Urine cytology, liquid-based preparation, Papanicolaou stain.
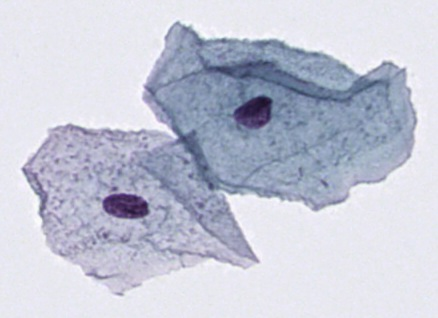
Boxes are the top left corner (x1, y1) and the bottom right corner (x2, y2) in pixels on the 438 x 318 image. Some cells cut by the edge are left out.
Superficial squamous cells: x1=143, y1=23, x2=417, y2=211; x1=23, y1=125, x2=257, y2=295
2 superficial squamous cells.